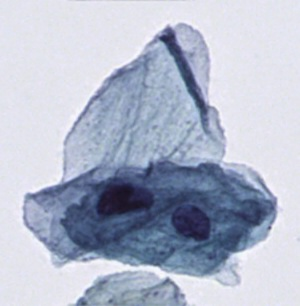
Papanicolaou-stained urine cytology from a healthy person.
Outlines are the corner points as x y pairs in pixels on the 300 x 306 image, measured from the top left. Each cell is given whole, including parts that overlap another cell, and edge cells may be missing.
1. Superficial squamous cell: [191 27 178 25 167 29 154 38 141 54 112 71 104 86 75 119 64 144 62 178 55 194 53 267 64 265 100 244 140 226 175 200 193 191 221 164 227 139 221 129 217 110 210 107 212 92 209 51 200 34]
2. Superficial squamous cell: [68 236 74 243 112 262 198 275 210 273 227 256 239 252 248 234 269 217 272 209 262 192 240 174 226 172 219 166 208 163 188 169 170 161 149 163 146 168 120 169 112 177 103 179 84 194 78 206 69 207 65 215]
3. Superficial squamous cell: [280 206 278 194 270 191 262 175 247 164 168 159 139 167 105 164 91 168 62 185 28 194 23 202 23 211 31 230 46 246 87 262 145 263 156 268 239 286 236 256 241 250 258 244 270 235]
3 superficial squamous cells.